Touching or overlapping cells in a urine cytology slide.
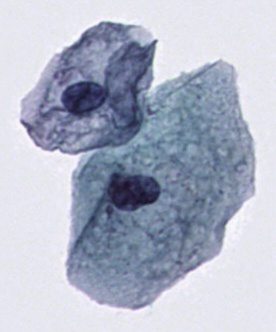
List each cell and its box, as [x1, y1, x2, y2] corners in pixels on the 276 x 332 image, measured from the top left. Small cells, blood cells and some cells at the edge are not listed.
Superficial squamous cells: [20, 22, 156, 154]; [66, 60, 256, 310]
Cells identified: 2 superficial squamous cells.